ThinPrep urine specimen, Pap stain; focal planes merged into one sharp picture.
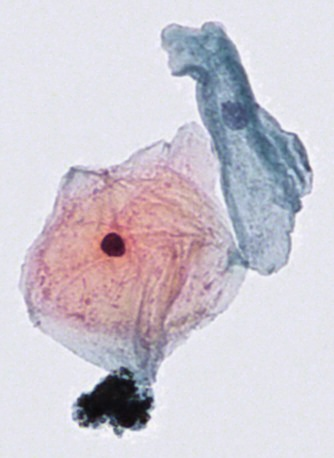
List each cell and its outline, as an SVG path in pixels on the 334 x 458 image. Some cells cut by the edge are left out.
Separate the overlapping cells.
2 superficial squamous cells.
- d="M169 25L161 31V43L169 57L172 75L193 79L195 83L200 115L211 136L213 155L219 163L221 193L237 237V257L251 270L263 275H272L284 267L291 255L295 217L303 207V197L313 186V171L305 147L299 137L281 129L276 120L258 105L240 56L221 23L211 21L199 27Z": superficial squamous cell
- d="M197 123L183 125L173 140L158 141L144 147L119 165L107 169L81 165L70 168L59 183L55 205L43 229L25 254L19 289L34 326L85 360L107 370L125 372L139 385H151L166 356L195 329L207 325L229 307L247 275L244 255L235 242L227 213L216 197L217 162L213 157L211 143L203 127Z": superficial squamous cell